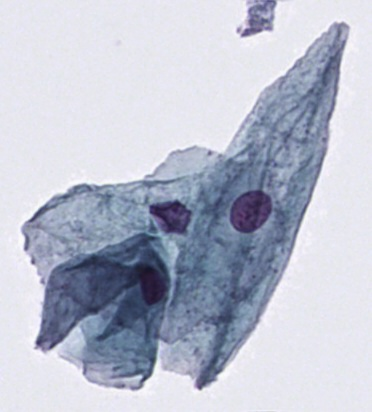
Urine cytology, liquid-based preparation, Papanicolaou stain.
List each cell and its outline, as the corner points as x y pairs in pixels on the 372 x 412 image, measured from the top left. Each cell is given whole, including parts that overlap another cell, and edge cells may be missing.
Superficial squamous cell at [344 21 334 22 284 76 270 84 258 96 254 108 223 155 212 160 202 176 198 191 198 218 189 238 174 258 174 289 158 322 158 338 162 343 161 366 170 372 190 377 198 388 210 386 238 354 260 322 292 258 300 224 328 151 328 126 340 84 340 62 350 34 350 27]
Superficial squamous cell at [274 158 268 156 229 161 223 155 208 149 187 149 173 154 163 165 156 180 123 181 112 186 94 183 69 186 24 223 30 262 46 289 65 290 85 310 115 322 123 329 151 334 176 343 202 323 221 327 226 323 230 311 261 283 274 252 284 239 285 216 276 198]
Superficial squamous cell at [160 240 150 236 136 238 84 256 70 258 54 266 44 281 46 295 42 322 36 339 39 351 54 350 79 365 84 377 93 384 138 392 143 388 156 366 158 333 172 294 172 274 162 254]
Cells identified: 3 superficial squamous cells.